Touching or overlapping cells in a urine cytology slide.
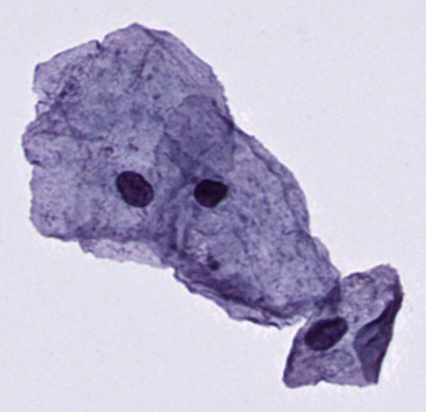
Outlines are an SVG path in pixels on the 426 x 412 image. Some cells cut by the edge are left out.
- d="M133 24L112 31L100 42H86L37 65L33 73V90L39 100L33 122L24 130L21 140L23 154L33 168L29 184V216L38 233L46 238L76 242L91 254L122 262L175 268L187 249L189 228L199 208L196 185L201 179L219 176L226 170L233 156V138L237 130L227 107L225 93L209 64L193 54L171 32Z": superficial squamous epithelial cell
- d="M184 98L165 125L155 148L156 155L148 170L149 183L144 193L146 209L137 228L146 247L173 271L174 277L190 293L207 299L226 316L237 321L258 326H287L321 314H337L342 302L340 273L332 264L321 238L312 236L308 232L306 200L292 171L269 154L255 136L245 134L230 123L215 99L207 95Z": superficial squamous epithelial cell
- d="M393 266L384 264L367 272L349 274L322 299L310 319L293 338L291 352L283 368L284 385L289 388H302L322 382L337 386H373L377 382L389 352L397 314L403 302L399 274Z": superficial squamous epithelial cell
Cells identified: 3 superficial squamous cells.